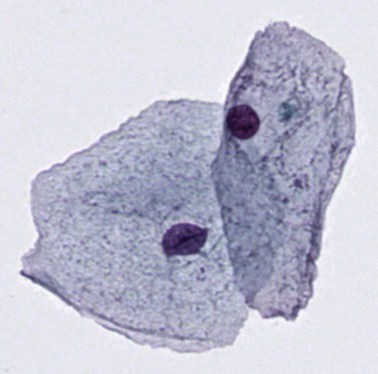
Urine cytology, liquid-based preparation, Papanicolaou stain.
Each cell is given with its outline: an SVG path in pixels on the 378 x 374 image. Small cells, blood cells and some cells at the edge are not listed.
- d="M274 21L255 35L243 65L229 85L221 117L223 136L213 161L212 176L235 283L247 305L265 317L293 321L313 296L327 208L355 143L353 88L345 73V61L342 56L309 33L285 21Z": superficial squamous epithelial cell
- d="M158 101L113 132L103 135L86 150L73 154L35 177L31 183V215L39 237L33 248L23 255L21 273L25 279L55 294L103 328L139 345L181 353H204L209 349L228 347L234 342L247 321L254 300L272 274L281 227V194L264 157L229 130L225 110L221 105L197 99Z": superficial squamous epithelial cell
2 superficial squamous cells.